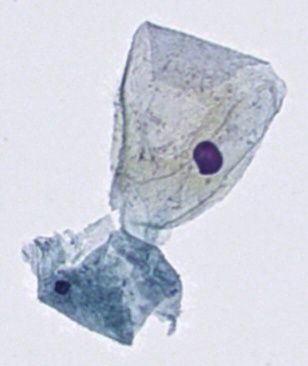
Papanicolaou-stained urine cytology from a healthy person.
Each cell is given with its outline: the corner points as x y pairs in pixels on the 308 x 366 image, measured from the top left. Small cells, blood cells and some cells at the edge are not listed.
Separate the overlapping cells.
In this view: 2 superficial squamous cells.
- [148 21 141 24 134 35 122 85 114 105 114 127 110 147 112 185 108 203 113 210 119 212 123 230 143 241 154 243 166 230 197 218 208 207 223 199 236 185 254 159 268 126 282 107 286 85 270 65 260 58 238 53]: superficial squamous cell
- [24 247 23 257 36 271 39 299 78 325 122 345 131 344 150 315 156 315 174 327 182 305 180 276 156 245 115 228 112 218 104 217 80 233 66 231 49 237 37 237]: superficial squamous cell